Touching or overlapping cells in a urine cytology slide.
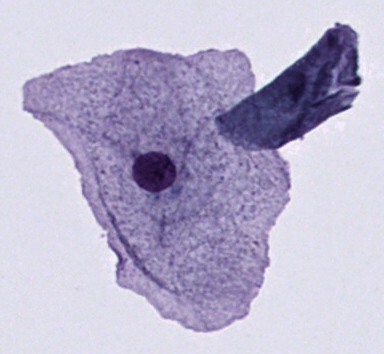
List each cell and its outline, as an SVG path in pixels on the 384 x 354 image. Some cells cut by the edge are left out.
- d="M348 25H337L329 29L310 51L268 86L220 113L216 118V129L227 140L246 149H278L290 141L298 140L334 115L350 109L362 87L358 67V35Z": superficial squamous cell
- d="M29 80L22 89V105L29 114L43 122L70 151L82 180V195L96 215L98 225L106 231L110 247L119 257L116 283L151 302L162 317L193 331H217L245 318L251 302L262 287L269 265L268 235L271 227L290 199V167L270 143L262 110L256 100V80L247 56L238 49H206L192 55H172L139 47L114 51L109 55H98L86 63L59 67Z": superficial squamous cell
In this view: 2 superficial squamous cells.